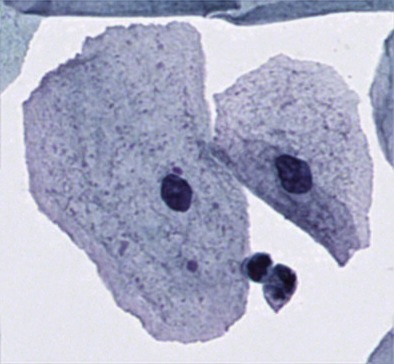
Urine cytology, liquid-based preparation, Papanicolaou stain.
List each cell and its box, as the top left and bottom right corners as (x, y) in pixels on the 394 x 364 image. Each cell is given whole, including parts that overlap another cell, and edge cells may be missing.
Superficial squamous cells: (209, 54), (373, 266); (23, 22), (271, 344)
In this view: 2 superficial squamous cells.